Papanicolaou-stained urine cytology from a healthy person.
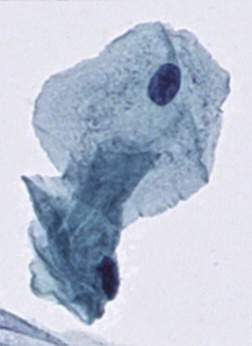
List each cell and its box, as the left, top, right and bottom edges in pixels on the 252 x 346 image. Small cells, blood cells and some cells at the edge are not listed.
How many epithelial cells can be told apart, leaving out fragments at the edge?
2 superficial squamous cells.
Superficial squamous cells: left=32, top=21, right=230, bottom=227; left=24, top=139, right=153, bottom=325